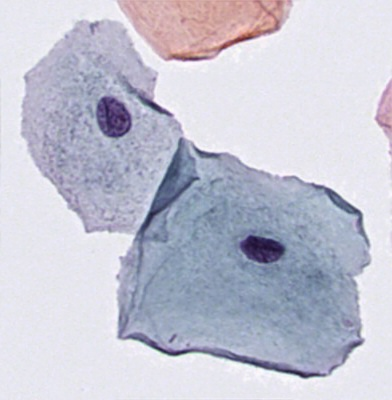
ThinPrep urine specimen, Pap stain; focal planes merged into one sharp picture.
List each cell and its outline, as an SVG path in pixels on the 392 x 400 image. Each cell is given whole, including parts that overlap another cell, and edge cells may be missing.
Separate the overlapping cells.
2 superficial squamous cells.
Superficial squamous cell at d="M83 20L25 75L22 135L39 171L56 186L70 208L79 215L87 232L94 234L105 230L132 234L147 217L169 207L191 182L194 176V148L185 138L175 115L155 101L158 76L139 56L127 28L116 20Z"
Superficial squamous cell at d="M184 140L154 194L148 216L120 260L119 338L141 342L170 356L204 352L216 358L296 374L302 378L330 375L343 365L352 350L364 342L358 308V287L354 276L365 269L372 258L370 243L362 226L361 212L326 186L304 182L296 176H274L269 172L244 166L232 154L199 150L190 141Z"